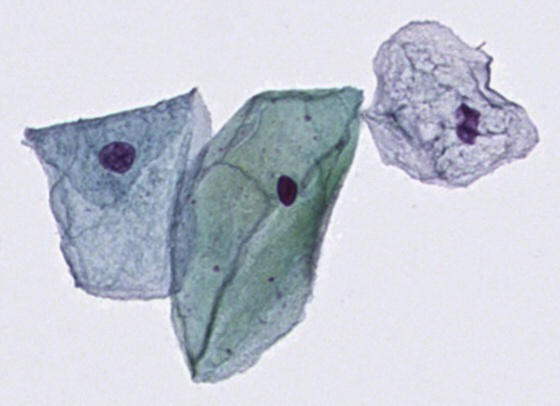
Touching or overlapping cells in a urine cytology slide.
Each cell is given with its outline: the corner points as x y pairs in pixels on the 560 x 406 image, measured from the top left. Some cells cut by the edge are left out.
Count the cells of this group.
3 superficial squamous cells.
- [379 47 372 63 378 78 378 89 373 103 363 111 362 119 371 131 385 165 400 168 422 183 460 189 468 187 498 167 524 158 537 145 540 139 538 130 525 110 499 92 489 89 492 74 491 56 482 49 473 49 460 41 444 24 436 21 413 21]: superficial squamous cell
- [198 90 187 91 156 105 124 113 58 123 48 127 30 127 22 133 25 145 36 153 49 179 50 207 58 226 60 251 68 263 74 283 90 295 118 301 153 301 169 297 192 271 205 241 216 245 241 243 263 213 268 200 264 188 240 167 223 160 214 149 212 117]: superficial squamous cell
- [360 90 354 87 258 93 233 114 229 122 184 169 168 213 166 242 170 267 170 320 178 347 194 382 219 383 246 372 268 347 284 337 305 317 306 305 314 292 320 253 332 209 348 177 360 136 364 101]: superficial squamous cell